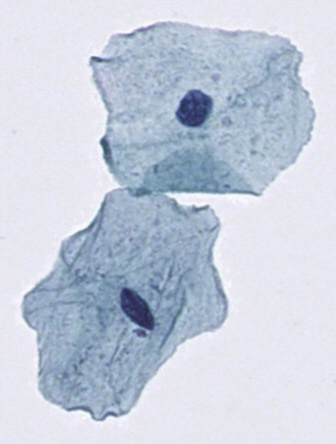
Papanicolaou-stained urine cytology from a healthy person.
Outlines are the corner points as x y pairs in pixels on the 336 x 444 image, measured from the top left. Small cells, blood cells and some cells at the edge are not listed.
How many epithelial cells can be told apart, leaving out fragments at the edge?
In this view: 2 superficial squamous cells.
- [91 58 93 80 108 112 106 132 100 140 104 162 120 186 137 194 198 192 260 196 269 183 298 158 300 150 311 138 314 108 298 76 302 56 292 44 280 36 252 30 230 32 178 22 160 22 126 34 117 34 111 38 100 56]: superficial squamous cell
- [208 205 180 204 166 192 151 186 114 188 106 194 91 224 67 237 58 252 56 266 26 294 20 308 22 318 38 335 38 388 47 401 64 410 88 413 94 420 124 416 135 407 150 378 180 344 193 336 222 326 228 316 228 300 212 254 220 232 220 220]: superficial squamous cell